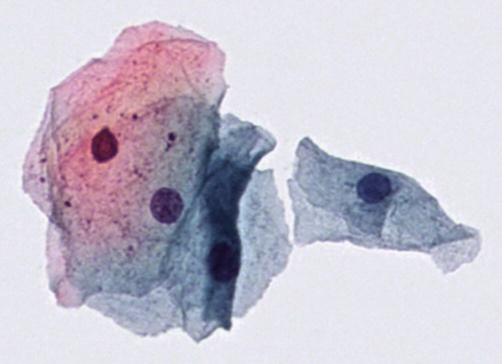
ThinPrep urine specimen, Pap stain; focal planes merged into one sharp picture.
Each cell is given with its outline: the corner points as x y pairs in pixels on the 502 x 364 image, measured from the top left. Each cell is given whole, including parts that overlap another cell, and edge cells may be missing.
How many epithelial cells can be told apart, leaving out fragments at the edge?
In this view: 4 superficial squamous cells.
1. Superficial squamous epithelial cell: [193 31 163 22 146 22 129 27 118 35 107 52 85 62 79 70 49 90 43 120 25 156 21 188 49 219 47 278 52 292 63 306 82 306 99 294 147 294 166 282 171 264 185 240 204 170 219 151 223 139 223 116 219 112 219 104 227 91 223 74 225 53 215 43]
2. Superficial squamous epithelial cell: [297 144 293 171 287 187 293 213 293 238 297 245 351 242 377 250 427 252 442 272 453 272 477 256 481 246 481 234 469 226 454 223 441 204 413 178 395 170 337 158 310 138]
3. Superficial squamous epithelial cell: [175 97 148 105 127 116 113 128 81 140 58 157 50 166 49 176 56 231 62 239 71 277 91 299 98 312 108 320 123 325 137 337 155 339 167 328 178 327 186 340 195 343 214 337 222 331 232 331 232 303 242 269 239 213 255 168 274 149 276 140 273 134 252 125 240 115 222 115 204 101]
4. Superficial squamous epithelial cell: [226 148 215 149 204 161 197 195 197 218 171 250 163 272 166 288 174 294 181 306 185 332 199 342 217 328 228 329 235 320 250 312 261 300 271 280 287 266 293 248 275 174 267 168 256 168 256 161 247 155]